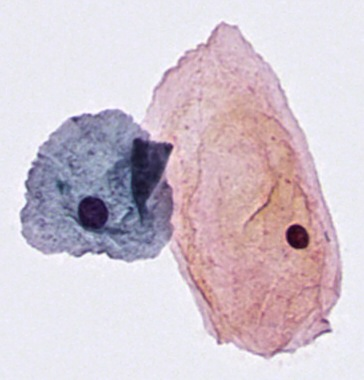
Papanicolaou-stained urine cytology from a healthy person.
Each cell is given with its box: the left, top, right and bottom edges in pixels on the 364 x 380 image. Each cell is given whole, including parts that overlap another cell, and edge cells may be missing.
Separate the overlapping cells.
2 superficial squamous cells.
- left=20, top=108, right=174, bottom=262: superficial squamous cell
- left=130, top=22, right=342, bottom=358: superficial squamous cell